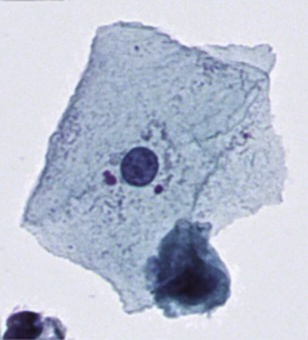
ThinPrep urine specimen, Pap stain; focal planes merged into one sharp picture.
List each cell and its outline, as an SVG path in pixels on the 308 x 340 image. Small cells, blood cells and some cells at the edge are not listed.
1. Superficial squamous epithelial cell: d="M266 44L250 48H192L178 43L158 28L139 22H116L98 28L92 40L86 70L48 142L44 170L28 197L22 216V228L34 235L48 252L95 271L111 283L128 313L138 314L156 306L165 287L209 237L230 223L255 213L262 206H274L282 202V190L288 172L286 153L274 129L268 97V74L276 64L274 50Z"
2. Superficial squamous epithelial cell: d="M204 224L178 223L162 240L148 270L154 301L162 313L170 318L206 314L220 308L229 300L230 273L210 244L212 230Z"
2 superficial squamous cells.